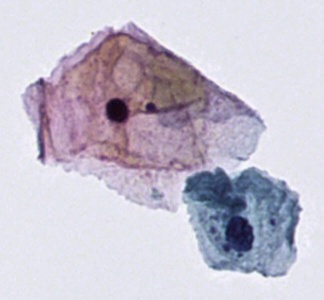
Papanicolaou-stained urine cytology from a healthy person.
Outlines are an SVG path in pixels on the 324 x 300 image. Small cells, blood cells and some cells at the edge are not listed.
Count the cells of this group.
2 superficial squamous cells.
Superficial squamous epithelial cell at d="M110 26L107 30L96 32L88 42L61 58L51 75L32 83L23 93V106L38 136V158L49 167L62 165L68 171L78 170L81 174H95L107 187L130 202L177 210L185 193L200 182L202 175H219L225 170L237 169L250 158L264 130L265 120L258 111L239 101L232 93L211 83L133 25L127 23L119 29Z"
Superficial squamous epithelial cell at d="M190 176L184 185L182 196L204 262L211 269L242 274L256 272L277 278L292 268L298 255L296 230L302 213L300 198L292 188L264 170L254 167L245 169L235 179H230L224 170L218 168Z"